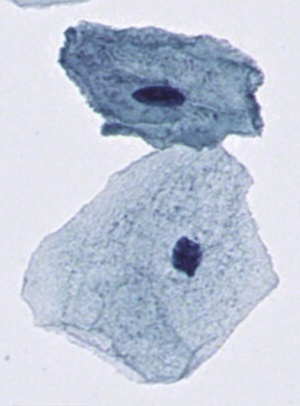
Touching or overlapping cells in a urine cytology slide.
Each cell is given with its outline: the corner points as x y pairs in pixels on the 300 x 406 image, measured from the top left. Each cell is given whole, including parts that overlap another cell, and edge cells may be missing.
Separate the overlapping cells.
In this view: 2 superficial squamous cells.
1. Superficial squamous cell: [66 29 64 47 58 55 58 61 93 110 106 119 102 125 102 135 130 135 144 139 150 146 166 149 174 144 208 147 218 144 229 135 258 137 262 134 264 122 256 93 264 80 263 73 254 59 225 40 212 35 180 35 156 27 114 29 89 21]
2. Superficial squamous cell: [216 143 178 143 151 152 130 163 126 169 120 169 111 176 95 200 81 208 64 227 42 240 30 258 20 293 29 305 38 328 54 331 86 348 113 366 124 378 149 385 176 383 185 379 218 351 239 323 245 320 260 300 275 290 280 281 258 234 258 223 248 209 246 195 253 184 252 177 241 162]